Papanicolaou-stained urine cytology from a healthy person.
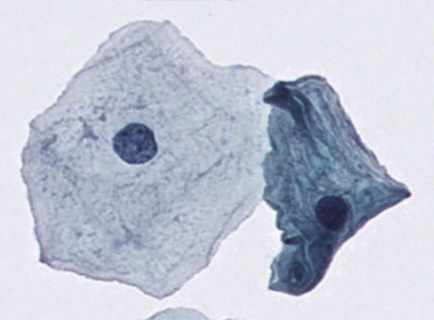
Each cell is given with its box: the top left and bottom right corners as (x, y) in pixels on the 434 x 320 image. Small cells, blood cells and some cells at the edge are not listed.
- (21, 20), (292, 298): superficial squamous epithelial cell
- (263, 74), (411, 268): superficial squamous epithelial cell
- (268, 234), (336, 297): urothelial cell
In this view: 2 superficial squamous cells and 1 urothelial cell.